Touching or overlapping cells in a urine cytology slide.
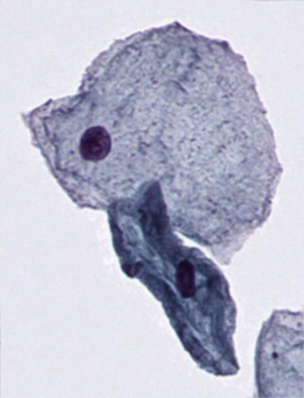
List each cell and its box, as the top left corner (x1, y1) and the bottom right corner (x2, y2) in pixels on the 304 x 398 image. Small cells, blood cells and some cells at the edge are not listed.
Superficial squamous epithelial cell at x1=24, y1=21, x2=282, y2=265
Superficial squamous epithelial cell at x1=107, y1=181, x2=240, y2=377
In this view: 2 superficial squamous cells.